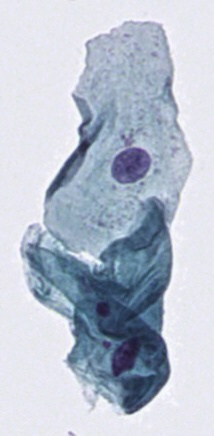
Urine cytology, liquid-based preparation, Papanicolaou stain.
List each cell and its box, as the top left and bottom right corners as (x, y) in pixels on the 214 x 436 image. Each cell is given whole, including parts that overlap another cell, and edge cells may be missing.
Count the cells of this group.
Cells identified: 2 superficial squamous cells.
1. Superficial squamous epithelial cell: (43, 22), (193, 260)
2. Superficial squamous epithelial cell: (23, 197), (174, 419)